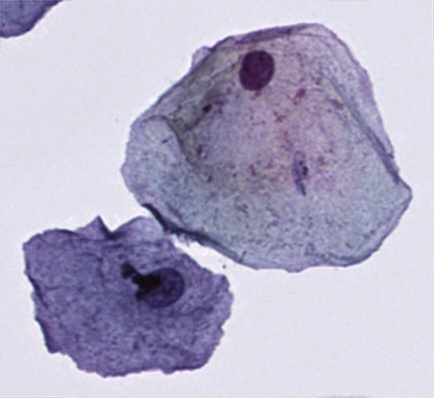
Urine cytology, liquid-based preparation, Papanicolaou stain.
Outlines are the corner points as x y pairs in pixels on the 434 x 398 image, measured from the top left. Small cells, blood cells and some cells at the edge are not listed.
Superficial squamous cell at [317 23 259 29 242 35 231 35 211 49 199 48 193 53 191 67 183 79 165 91 136 118 129 133 121 177 139 205 150 212 167 232 185 243 197 243 213 248 235 263 247 267 281 269 291 273 299 273 307 267 349 267 360 263 392 232 403 211 409 207 413 197 411 189 399 176 393 145 381 124 368 74 346 44 327 27]
Superficial squamous cell at [149 215 139 215 115 231 109 231 99 217 78 231 49 229 31 237 23 247 25 277 31 285 33 315 43 329 46 347 53 353 69 355 82 371 101 377 124 377 143 371 159 371 168 375 179 371 191 371 205 365 223 339 223 328 235 301 231 283 226 277 203 268 179 249 169 229]
Cells identified: 2 superficial squamous cells.